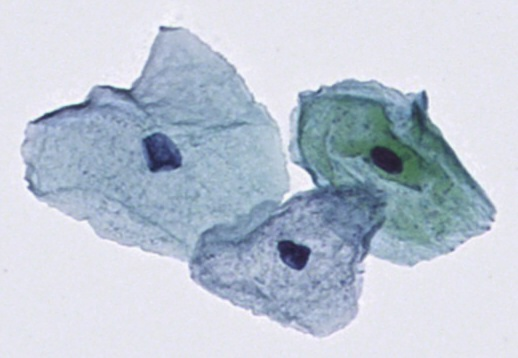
Urine cytology, liquid-based preparation, Papanicolaou stain.
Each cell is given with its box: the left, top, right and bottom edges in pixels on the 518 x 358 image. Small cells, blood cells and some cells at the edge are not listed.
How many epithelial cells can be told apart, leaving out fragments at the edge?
Cells identified: 3 superficial squamous cells.
- left=21, top=27, right=289, bottom=261: superficial squamous epithelial cell
- left=288, top=79, right=497, bottom=267: superficial squamous epithelial cell
- left=189, top=181, right=387, bottom=337: superficial squamous epithelial cell